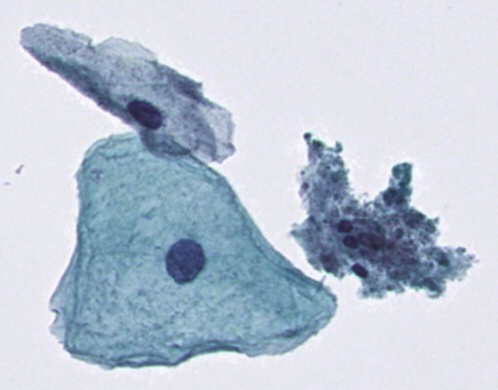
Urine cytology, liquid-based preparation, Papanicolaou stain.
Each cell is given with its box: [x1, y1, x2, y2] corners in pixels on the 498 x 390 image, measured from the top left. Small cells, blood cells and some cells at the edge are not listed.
- [19, 25, 235, 163]: superficial squamous cell
- [49, 131, 339, 369]: superficial squamous cell
In this view: 2 superficial squamous cells.